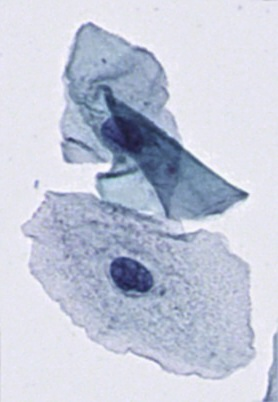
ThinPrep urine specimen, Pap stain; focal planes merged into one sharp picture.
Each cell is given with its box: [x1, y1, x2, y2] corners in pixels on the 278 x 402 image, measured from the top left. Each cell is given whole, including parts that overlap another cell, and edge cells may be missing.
1. Superficial squamous epithelial cell: [60, 23, 247, 223]
2. Superficial squamous epithelial cell: [21, 193, 257, 381]
Cells identified: 2 superficial squamous cells.